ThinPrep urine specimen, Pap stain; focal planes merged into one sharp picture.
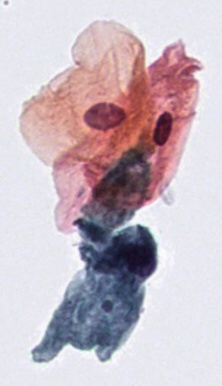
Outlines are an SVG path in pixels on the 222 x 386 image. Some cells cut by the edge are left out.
1. Superficial squamous cell: d="M114 21L92 23L76 38L71 49L72 65L55 75L39 93L25 101L19 116V130L30 150L55 173H77L92 193L112 174L127 173L148 165L161 114L142 43L127 27Z"
2. Superficial squamous cell: d="M181 39L176 38L112 94L92 117L83 138L55 162L52 182L58 228L63 233L73 235L128 223L154 204L169 186L180 163L196 114L199 78L202 72V60Z"
Cells identified: 2 superficial squamous cells.